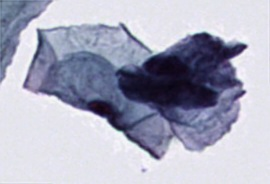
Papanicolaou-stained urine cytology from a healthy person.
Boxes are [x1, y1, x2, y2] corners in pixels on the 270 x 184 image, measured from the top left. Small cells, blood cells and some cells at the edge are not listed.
Superficial squamous cells: [23, 24, 181, 158]; [117, 32, 245, 152]
2 superficial squamous cells.